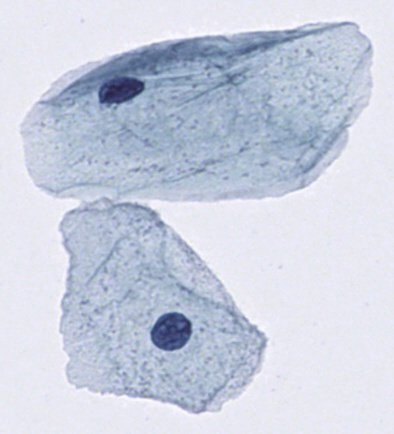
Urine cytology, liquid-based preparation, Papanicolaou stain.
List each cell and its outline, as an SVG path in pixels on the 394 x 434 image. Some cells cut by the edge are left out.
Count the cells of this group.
In this view: 2 superficial squamous cells.
Superficial squamous epithelial cell at d="M370 41L353 22L309 23L287 31H251L228 37L208 35L193 39H172L139 47L101 61H93L65 73L25 117L21 127L25 165L31 179L49 195L63 199H81L87 203H121L141 199H264L305 188L339 155L349 140L350 125L369 103L373 88L370 73L373 49Z"
Superficial squamous epithelial cell at d="M68 212L59 226L71 259L61 300L59 329L69 357L65 375L70 383L79 389L103 395L155 399L191 413H214L229 399L240 396L259 373L267 339L264 333L245 319L217 275L150 206L137 201L118 203L102 197Z"